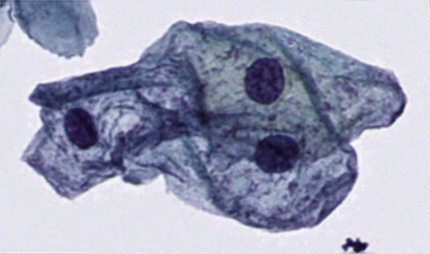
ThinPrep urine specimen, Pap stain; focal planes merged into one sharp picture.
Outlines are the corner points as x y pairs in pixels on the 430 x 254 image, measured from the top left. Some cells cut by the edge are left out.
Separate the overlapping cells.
Cells identified: 3 superficial squamous cells.
1. Superficial squamous cell: [143 55 145 62 162 66 180 91 181 104 173 110 174 118 216 138 249 141 259 161 275 169 301 167 329 159 362 131 383 129 392 124 403 113 407 97 396 75 389 70 361 63 289 29 265 23 225 25 214 21 179 21]
2. Superficial squamous cell: [196 78 170 61 146 55 130 67 105 69 38 85 29 99 40 107 43 125 24 151 23 160 43 175 63 199 75 199 97 184 120 175 125 163 139 152 163 141 177 139 205 123 207 112 195 98]
3. Superficial squamous cell: [359 161 355 149 340 138 331 123 305 95 290 95 267 111 247 109 238 113 219 113 202 105 186 111 155 109 148 115 145 123 127 135 121 143 121 175 127 183 142 185 162 175 169 193 183 203 273 233 286 233 320 224 340 206 355 187]